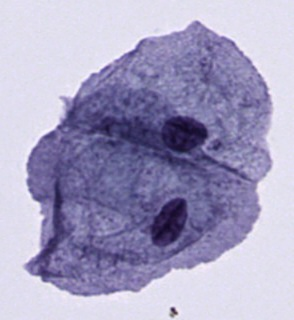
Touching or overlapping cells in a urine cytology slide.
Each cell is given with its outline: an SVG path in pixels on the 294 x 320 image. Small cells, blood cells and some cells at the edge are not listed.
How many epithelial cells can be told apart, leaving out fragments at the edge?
Cells identified: 2 superficial squamous cells.
Superficial squamous cell at d="M65 112L63 126L69 134L96 138L120 148H137L151 152L165 160L181 175L197 178L220 194L239 186H255L271 168L267 134L273 115V103L265 81L232 40L211 32L200 22L189 24L182 32L154 36L141 41L130 53L86 79Z"
Superficial squamous cell at d="M31 152L30 168L35 181L34 196L43 206L44 215L41 223V248L38 255L30 259L25 268L47 284L72 294L98 296L113 292H135L144 289L149 282L171 270H188L211 262L241 242L261 214L254 183L231 168L203 156L173 154L151 132L137 126L110 122L95 132H84L62 124L42 137Z"